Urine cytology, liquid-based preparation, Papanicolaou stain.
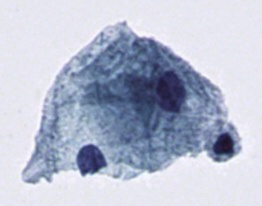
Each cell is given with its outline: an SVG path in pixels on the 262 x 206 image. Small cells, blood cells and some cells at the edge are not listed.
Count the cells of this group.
2 superficial squamous cells.
1. Superficial squamous epithelial cell: d="M105 29L99 36L93 57L78 68L75 78L82 115L95 145L103 151L111 165L122 173L138 175L143 171H159L183 155H194L206 150L229 124L225 99L220 88L199 75L179 55L157 40L134 36L126 23Z"
2. Superficial squamous epithelial cell: d="M125 20L108 26L53 80L43 104L31 159L23 175L25 184L36 185L50 180L62 170L72 169L105 180L137 178L145 173L167 170L172 148L168 99L149 43Z"